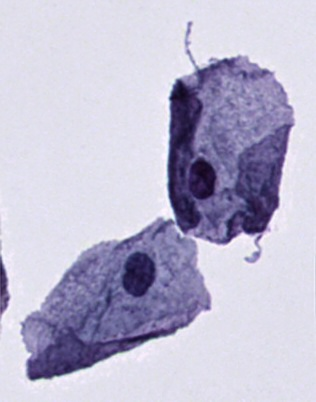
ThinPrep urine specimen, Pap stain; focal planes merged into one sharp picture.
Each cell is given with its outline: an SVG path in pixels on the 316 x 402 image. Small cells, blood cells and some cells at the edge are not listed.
- d="M242 55L208 63L202 71L177 80L170 93V151L166 172L168 199L174 219L186 235L219 245L230 242L238 233L249 235L252 239L263 235L272 213L280 203V181L288 134L294 124V112L284 87L268 69L258 67Z": superficial squamous epithelial cell
- d="M193 238L179 232L173 220L162 217L132 237L104 241L83 252L50 291L42 307L28 315L22 323V339L30 354L26 365V377L39 381L80 371L116 353L130 351L154 338L176 333L178 329L191 324L212 305V297L198 268V245Z": superficial squamous epithelial cell
In this view: 2 superficial squamous cells.